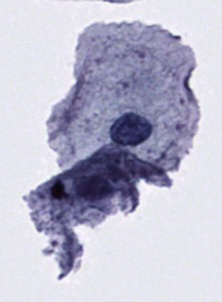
Papanicolaou-stained urine cytology from a healthy person.
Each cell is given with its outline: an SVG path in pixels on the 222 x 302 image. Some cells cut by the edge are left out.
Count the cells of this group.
Cells identified: 2 superficial squamous cells.
- d="M95 23L79 36L73 69L77 83L52 109L47 121V143L58 154L64 168L82 176L109 177L115 181L139 179L152 185L167 187L170 175L190 151L201 115L196 97L188 85L195 67V55L178 36L157 25L140 21Z": superficial squamous epithelial cell
- d="M166 174L155 169L147 172L141 163L123 150L107 147L29 191L25 202L31 210V221L47 235L51 245L60 254L62 275L73 273L83 258L82 247L73 234V228L79 225L94 227L111 215L134 211L139 203L138 180L148 175L150 183L167 187L169 179Z": superficial squamous epithelial cell